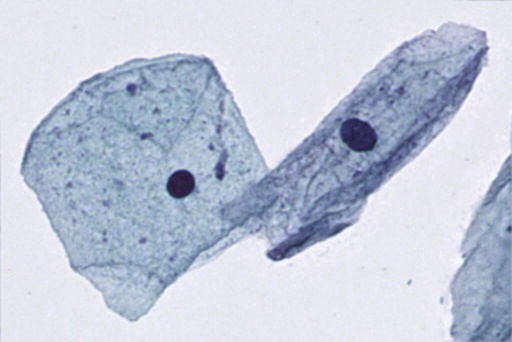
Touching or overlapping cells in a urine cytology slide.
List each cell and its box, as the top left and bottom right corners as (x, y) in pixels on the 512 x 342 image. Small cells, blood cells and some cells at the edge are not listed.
Superficial squamous cells: (230, 23), (488, 261); (20, 53), (280, 321)
2 superficial squamous cells.